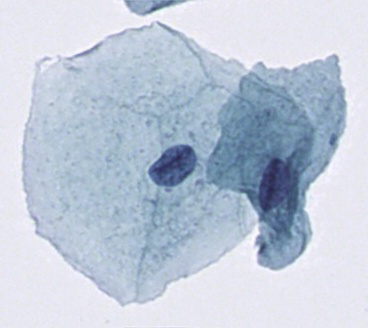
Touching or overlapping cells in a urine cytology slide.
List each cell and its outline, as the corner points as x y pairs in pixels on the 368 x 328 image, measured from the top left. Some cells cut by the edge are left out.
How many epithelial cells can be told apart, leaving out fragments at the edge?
Cells identified: 2 superficial squamous cells.
Superficial squamous epithelial cell at [162 22 124 30 107 37 82 54 61 58 45 66 34 80 32 106 24 130 22 183 26 190 26 206 35 230 52 243 76 270 122 304 151 301 163 293 172 280 189 276 212 264 245 239 254 227 254 212 263 213 280 198 296 190 293 157 304 140 304 119 298 106 288 96 271 90 258 76 246 72 242 62 220 58]
Superficial squamous epithelial cell at [335 56 289 70 258 64 243 77 234 95 227 99 220 110 220 135 208 159 208 176 220 188 245 194 258 214 260 229 256 242 256 260 262 268 286 268 304 252 310 242 312 224 306 211 306 190 326 170 346 126 346 94 340 78 340 64]